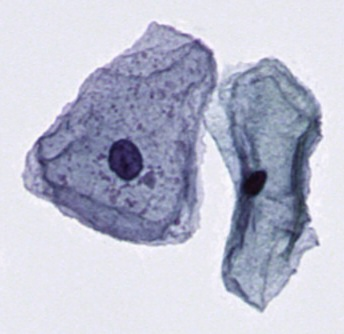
Touching or overlapping cells in a urine cytology slide.
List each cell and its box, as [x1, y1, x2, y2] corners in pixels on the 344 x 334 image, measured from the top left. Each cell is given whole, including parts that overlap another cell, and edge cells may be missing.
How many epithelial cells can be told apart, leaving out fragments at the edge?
2 superficial squamous cells.
Superficial squamous epithelial cell at [22, 21, 218, 245]
Superficial squamous epithelial cell at [202, 57, 322, 311]